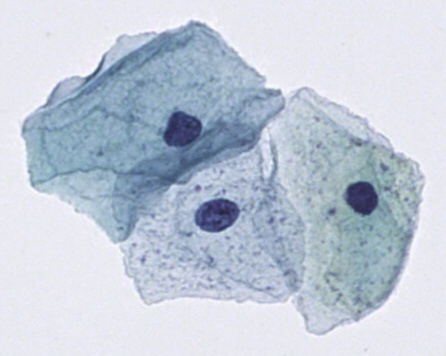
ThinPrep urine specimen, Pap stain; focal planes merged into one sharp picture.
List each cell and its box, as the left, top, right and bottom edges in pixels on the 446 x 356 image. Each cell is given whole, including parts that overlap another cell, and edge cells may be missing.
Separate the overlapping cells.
In this view: 3 superficial squamous cells.
Superficial squamous cell at left=21, top=22, right=285, bottom=242
Superficial squamous cell at left=263, top=88, right=425, bottom=334
Superficial squamous cell at left=117, top=124, right=305, bottom=304